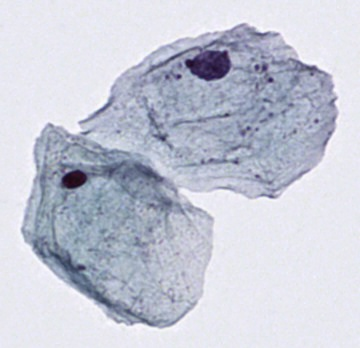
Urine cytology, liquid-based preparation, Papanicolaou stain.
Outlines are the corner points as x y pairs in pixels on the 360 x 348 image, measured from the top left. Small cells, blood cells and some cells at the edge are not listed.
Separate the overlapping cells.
In this view: 2 superficial squamous cells.
- [332 76 322 69 304 64 297 57 294 48 278 33 260 32 249 24 239 24 222 32 206 32 193 38 174 40 155 49 148 58 118 78 105 106 81 122 80 137 87 144 89 160 107 171 125 191 141 200 156 200 167 187 178 187 190 192 231 190 248 198 277 198 295 180 310 172 324 156 326 143 338 120]: superficial squamous cell
- [46 124 34 145 38 173 22 221 24 240 54 274 94 300 114 321 120 324 146 324 156 328 174 325 196 306 202 296 204 276 212 256 214 218 187 201 169 179 164 178 144 158 118 150 106 150 88 138 71 134 61 126]: superficial squamous cell